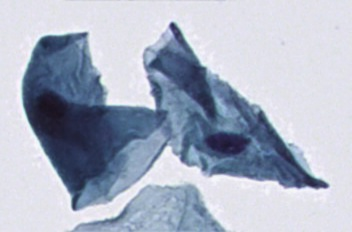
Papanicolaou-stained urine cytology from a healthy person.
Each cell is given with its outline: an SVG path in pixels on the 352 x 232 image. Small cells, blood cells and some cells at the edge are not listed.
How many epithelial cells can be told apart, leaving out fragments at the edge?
2 superficial squamous cells.
Superficial squamous cell at d="M87 31L41 36L27 63L22 103L36 138L69 194L70 210L77 212L109 204L115 197L129 190L153 168L167 148L173 132L171 120L165 111L140 106H108V89L101 82L100 70L92 63Z"
Superficial squamous cell at d="M144 50L142 60L167 143L182 164L197 168L206 176H239L262 182H276L284 188L324 190L328 187V183L313 177L306 166L302 151L280 137L263 111L243 99L222 78L212 74L198 62L176 24H168L159 40Z"